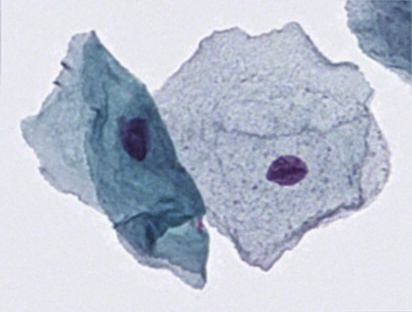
Papanicolaou-stained urine cytology from a healthy person.
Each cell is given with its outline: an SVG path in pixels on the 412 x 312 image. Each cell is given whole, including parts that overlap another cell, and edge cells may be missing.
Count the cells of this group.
In this view: 3 superficial squamous cells.
Superficial squamous cell at d="M347 1L344 6L346 23L350 32L356 36L362 52L400 78L410 81V77Z"
Superficial squamous cell at d="M74 36L60 66L53 91L46 98L40 112L25 118L20 126L22 136L38 155L41 175L58 191L74 194L104 213L116 227L132 220H143L158 228H177L198 221L204 210L200 193L190 174L178 162L172 136L145 85L119 64L94 33L84 32Z"
Superficial squamous cell at d="M298 22L257 36H251L238 27L225 28L207 35L192 58L154 94L152 109L146 117L141 135L138 138H125L126 162L112 175L117 186L130 190L142 199L147 213L154 220L163 224H177L204 219L210 228L230 238L240 258L258 270H270L286 250L294 248L310 230L342 220L373 203L390 178V148L370 110V102L374 98L373 89L354 62H332L324 57Z"